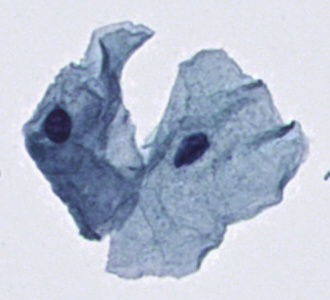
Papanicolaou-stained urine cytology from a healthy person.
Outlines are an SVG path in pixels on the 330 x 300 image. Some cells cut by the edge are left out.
- d="M135 22H119L97 29L84 56L58 73L39 102L35 114L23 126V138L29 156L45 174L55 194L66 204L80 233L89 240L105 238L129 218L137 206L139 186L145 170L142 154L135 140L133 120L123 106L121 72L126 62L153 34L149 27Z": superficial squamous epithelial cell
- d="M220 49L210 48L197 52L183 61L177 71L165 116L143 148V164L129 178L135 198L111 234L107 257V271L110 274L127 280H139L145 276L180 278L196 272L210 251L223 242L225 229L229 224L255 217L281 201L285 184L293 178L309 154V142L301 126L278 115L265 82L248 77L227 53Z": superficial squamous epithelial cell
In this view: 2 superficial squamous cells.